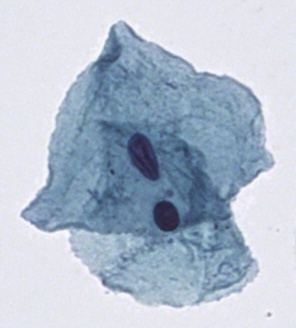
ThinPrep urine specimen, Pap stain; focal planes merged into one sharp picture.
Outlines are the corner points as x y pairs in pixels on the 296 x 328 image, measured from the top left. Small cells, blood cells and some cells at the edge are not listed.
1. Superficial squamous epithelial cell: [260 100 248 86 229 76 198 73 189 62 140 38 126 22 117 22 111 28 98 60 88 66 70 86 57 112 56 129 48 147 47 182 34 202 25 208 22 216 44 232 72 228 98 234 174 234 189 224 219 218 227 212 229 201 244 184 258 174 270 170 274 165 274 156 266 149 266 124]
2. Superficial squamous epithelial cell: [111 135 100 176 100 186 70 233 72 250 92 270 104 288 117 294 129 294 145 306 194 306 216 302 240 292 258 276 260 266 248 250 246 240 230 212 230 206 214 192 202 158 185 139 169 130 133 130]
Cells identified: 2 superficial squamous cells.